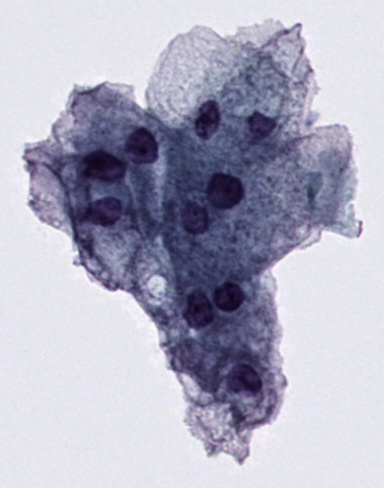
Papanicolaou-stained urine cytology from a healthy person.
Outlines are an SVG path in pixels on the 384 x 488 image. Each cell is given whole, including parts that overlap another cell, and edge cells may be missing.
Superficial squamous cell at d="M300 27L284 28L279 21L269 20L247 26L232 37L223 38L207 26H196L187 33L176 36L162 52L146 88V106L166 131L168 175L180 188L189 190L203 177L215 171L226 172L246 182L259 170L288 154L298 139L311 128L314 118L310 114V104L316 95L317 85L313 68L306 58V42Z"
Superficial squamous cell at d="M80 84L71 90L66 110L54 122L51 137L44 142L28 145L22 154L30 176L28 206L44 224L60 228L70 235L76 246L78 262L91 281L108 290H130L147 272L151 253L162 228L166 131L156 118L139 107L132 86L116 82H104L96 86Z"
Superficial squamous cell at d="M348 130L335 124L282 136L270 142H256L223 135L200 143L193 142L182 134H174L160 237L180 276L191 284L210 288L220 282L243 280L266 271L292 250L307 248L316 243L326 230L357 237L362 230L354 209L358 172L354 162V145Z"
Superficial squamous cell at d="M156 209L135 244L126 275L134 297L145 312L159 363L165 369H172L195 358L212 338L233 323L245 303L246 293L211 235Z"
Superficial squamous cell at d="M168 246L166 249L170 284L184 319L198 332V342L223 362L237 364L252 372H281L282 326L276 312V281L256 261L230 248L198 244Z"
Superficial squamous cell at d="M209 328L168 352L167 362L182 381L186 400V426L204 445L209 455L228 454L239 462H246L250 456L249 434L258 427L274 422L284 404L288 380L282 368L280 348L275 344L264 350H255L228 332Z"
Cells identified: 6 superficial squamous cells.